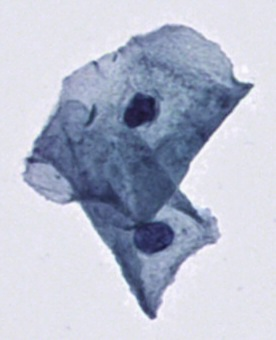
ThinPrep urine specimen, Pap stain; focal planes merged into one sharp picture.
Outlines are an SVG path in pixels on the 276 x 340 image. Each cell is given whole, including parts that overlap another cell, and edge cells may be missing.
Superficial squamous epithelial cell at d="M252 86L236 82L233 78L232 66L219 46L188 26L168 24L153 32L139 34L120 50L100 57L65 77L60 90V100L32 146V152L24 164L22 178L28 186L54 203L104 204L116 209L130 223L148 221L176 192L193 157Z"
Superficial squamous epithelial cell at d="M94 134L89 139L80 162L78 198L93 226L116 258L137 302L147 317L154 318L160 309L165 290L183 262L199 250L216 244L220 239V228L213 213L196 207L177 190L175 182L160 162L136 136L122 134L111 138Z"
In this view: 2 superficial squamous cells.